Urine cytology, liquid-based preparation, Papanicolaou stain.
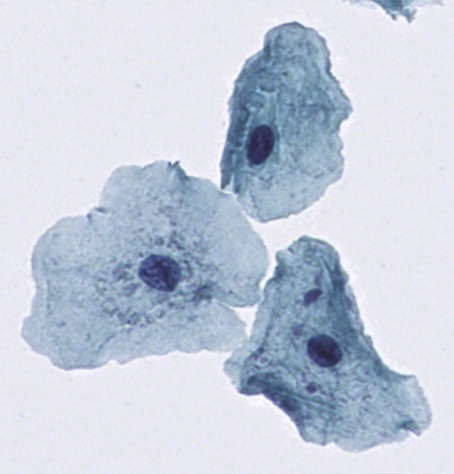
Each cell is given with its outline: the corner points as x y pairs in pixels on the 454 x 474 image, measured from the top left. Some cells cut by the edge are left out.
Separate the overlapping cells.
3 superficial squamous cells.
1. Superficial squamous cell: [293 21 267 31 262 50 246 61 229 99 229 130 219 169 219 186 240 203 250 218 257 221 276 221 299 213 319 200 327 187 343 173 343 142 339 137 341 123 351 114 351 103 331 73 329 49 317 31]
2. Superficial squamous cell: [234 198 220 192 209 180 187 174 175 161 156 161 145 167 127 165 117 168 107 179 98 205 85 217 67 217 57 221 35 243 31 253 31 271 37 290 31 313 21 327 23 338 31 348 49 358 59 369 97 369 109 361 127 363 139 357 164 355 173 351 194 353 204 349 234 350 247 337 245 322 236 309 259 303 261 283 269 268 267 248]
3. Superficial squamous cell: [281 249 275 257 272 277 263 290 263 299 257 309 251 335 231 354 224 365 236 389 243 395 265 395 297 423 299 433 305 441 319 445 335 443 346 451 364 451 385 443 397 443 424 432 431 424 431 407 413 376 395 373 381 363 365 330 351 291 349 277 341 267 336 251 329 243 311 237 299 237 287 249]